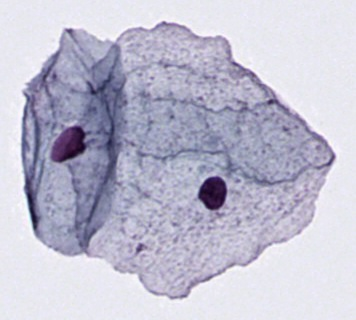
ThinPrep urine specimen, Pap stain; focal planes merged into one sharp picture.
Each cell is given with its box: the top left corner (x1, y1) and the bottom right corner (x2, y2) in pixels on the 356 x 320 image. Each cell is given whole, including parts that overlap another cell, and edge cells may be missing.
Superficial squamous cell at x1=22, y1=28, x2=126, y2=256
Superficial squamous cell at x1=76, y1=22, x2=334, y2=300
2 superficial squamous cells.